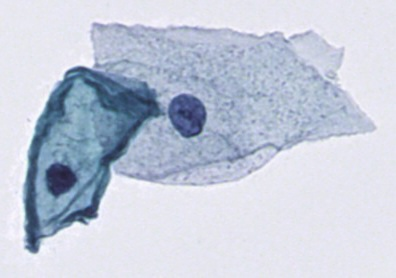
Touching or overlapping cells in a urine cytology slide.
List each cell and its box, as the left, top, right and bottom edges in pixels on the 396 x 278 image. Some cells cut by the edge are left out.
Superficial squamous cells: left=84, top=23, right=376, bottom=185; left=22, top=67, right=160, bottom=253
In this view: 2 superficial squamous cells.